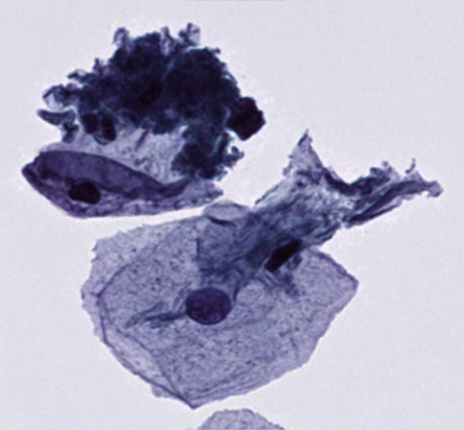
Touching or overlapping cells in a urine cytology slide.
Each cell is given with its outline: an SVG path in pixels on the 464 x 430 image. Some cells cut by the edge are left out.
Superficial squamous cell at d="M22 170L26 180L36 191L50 199L64 213L78 219L141 215L144 212L143 203L161 192L154 182L103 155L83 152L64 143L44 146Z"
Superficial squamous cell at d="M229 201H219L210 205L199 217H187L161 225H140L99 240L92 251L90 276L82 286V303L92 319L94 331L115 358L128 371L147 382L157 397L177 399L196 409L226 397L246 394L304 364L334 317L344 309L358 288V281L317 246L297 233L279 229L263 214Z"
Cells identified: 2 superficial squamous cells.